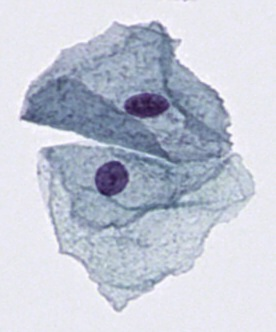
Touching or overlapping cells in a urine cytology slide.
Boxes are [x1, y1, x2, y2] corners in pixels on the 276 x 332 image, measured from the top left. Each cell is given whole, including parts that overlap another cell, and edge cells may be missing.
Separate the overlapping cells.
In this view: 2 superficial squamous cells.
1. Superficial squamous cell: [20, 22, 232, 166]
2. Superficial squamous cell: [36, 142, 254, 312]